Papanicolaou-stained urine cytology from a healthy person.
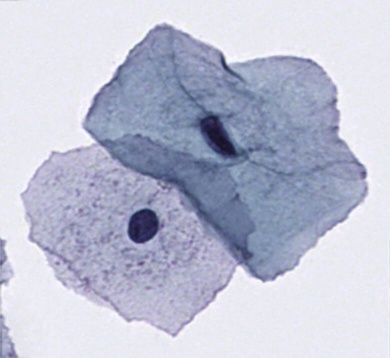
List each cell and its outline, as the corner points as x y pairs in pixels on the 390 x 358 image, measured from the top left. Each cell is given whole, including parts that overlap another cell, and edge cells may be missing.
Superficial squamous epithelial cell at [153 27 147 37 132 48 112 80 95 95 89 112 85 115 83 129 96 138 119 164 142 175 169 183 180 190 187 205 244 270 261 281 273 281 295 268 322 235 340 224 362 202 369 191 365 165 351 153 339 136 341 116 337 107 337 90 322 67 310 59 281 55 229 65 222 52 213 45 195 40 165 23]
Superficial squamous epithelial cell at [51 153 37 169 23 195 29 237 41 247 58 280 93 304 109 307 128 321 145 321 175 337 211 303 218 292 229 285 238 264 248 257 251 251 253 217 241 198 230 171 212 153 194 155 163 145 145 135 123 135 107 143]
Cells identified: 2 superficial squamous cells.